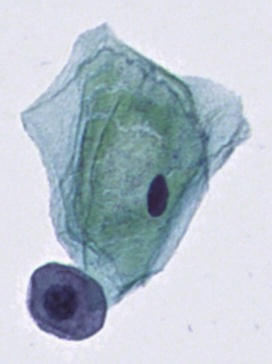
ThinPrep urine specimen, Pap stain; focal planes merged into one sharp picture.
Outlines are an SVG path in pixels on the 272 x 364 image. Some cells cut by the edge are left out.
- d="M99 26L79 36L66 68L58 74L49 89L24 110L22 124L40 150L50 184V216L59 242L75 265L80 266L95 283L104 302L114 304L128 292L147 283L165 267L180 244L193 214L206 196L213 172L229 159L241 143L249 139L252 130L245 120L240 98L234 93L202 77L178 78L120 41L110 26Z": superficial squamous cell
- d="M40 266L32 275L26 296V308L36 324L52 336L64 340H87L95 335L106 320L108 308L97 283L70 265L50 262Z": superficial squamous cell
Cells identified: 2 superficial squamous cells.